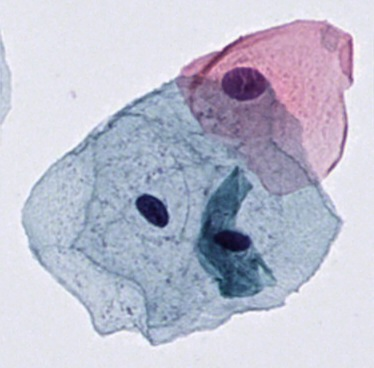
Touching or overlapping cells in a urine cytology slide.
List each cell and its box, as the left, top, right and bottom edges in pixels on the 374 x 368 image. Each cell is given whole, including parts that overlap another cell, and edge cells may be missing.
Superficial squamous cells: left=175, top=20, right=355, bottom=194; left=22, top=77, right=344, bottom=347; left=195, top=167, right=278, bottom=299
Cells identified: 3 superficial squamous cells.